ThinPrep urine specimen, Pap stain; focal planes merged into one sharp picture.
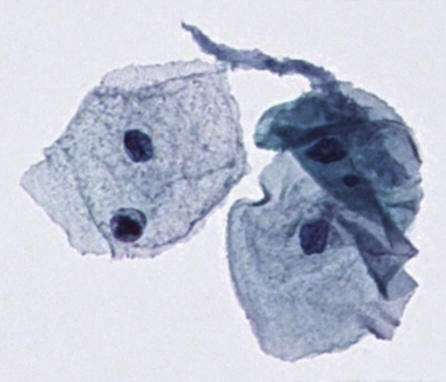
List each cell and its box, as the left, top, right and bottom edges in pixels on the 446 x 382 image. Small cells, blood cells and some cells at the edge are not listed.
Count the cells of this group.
In this view: 3 superficial squamous cells.
1. Superficial squamous cell: left=253, top=73, right=423, bottom=241
2. Superficial squamous cell: left=20, top=59, right=249, bottom=258
3. Superficial squamous cell: left=225, top=155, right=418, bottom=361